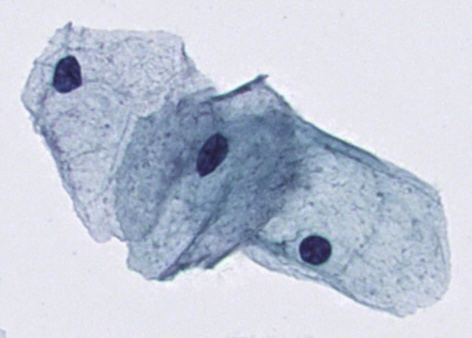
Papanicolaou-stained urine cytology from a healthy person.
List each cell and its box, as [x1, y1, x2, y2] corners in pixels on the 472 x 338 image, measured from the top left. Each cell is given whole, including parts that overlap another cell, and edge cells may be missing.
1. Superficial squamous cell: [22, 23, 222, 243]
2. Superficial squamous cell: [114, 77, 317, 283]
3. Superficial squamous cell: [218, 117, 452, 317]
In this view: 3 superficial squamous cells.